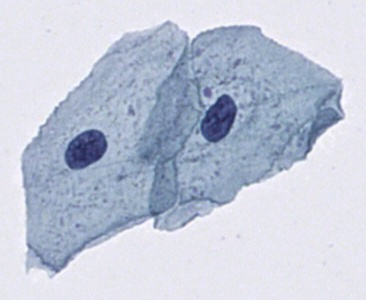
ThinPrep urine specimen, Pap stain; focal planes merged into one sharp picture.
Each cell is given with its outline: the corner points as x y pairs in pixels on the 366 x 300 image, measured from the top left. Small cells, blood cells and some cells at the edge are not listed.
- [339 78 307 60 303 54 269 39 257 26 213 28 190 41 181 60 159 86 155 104 137 144 137 159 141 164 148 165 153 172 149 200 154 227 164 232 183 228 185 224 209 215 217 206 230 203 243 187 263 182 305 158 321 134 341 121 345 115 341 108 343 84]: superficial squamous cell
- [175 23 164 22 154 28 121 36 101 56 88 77 59 104 49 120 41 126 37 138 26 148 21 157 21 171 27 200 25 236 29 252 25 263 29 268 58 274 82 251 165 211 177 197 175 162 187 140 198 130 203 120 204 105 189 62 189 40]: superficial squamous cell
In this view: 2 superficial squamous cells.